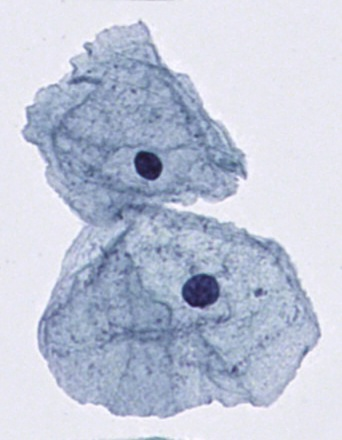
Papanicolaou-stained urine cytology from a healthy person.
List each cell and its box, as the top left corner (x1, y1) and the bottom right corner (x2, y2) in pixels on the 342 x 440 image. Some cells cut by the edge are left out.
1. Superficial squamous cell: x1=21, y1=22, x2=247, y2=226
2. Superficial squamous cell: x1=37, y1=204, x2=321, y2=418
Cells identified: 2 superficial squamous cells.